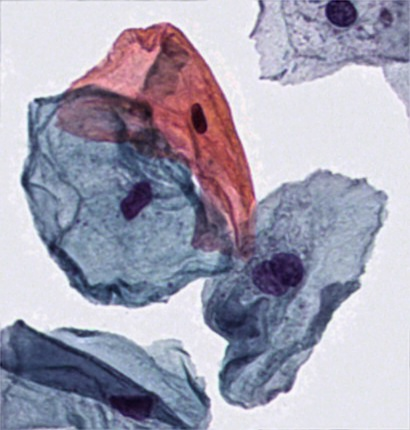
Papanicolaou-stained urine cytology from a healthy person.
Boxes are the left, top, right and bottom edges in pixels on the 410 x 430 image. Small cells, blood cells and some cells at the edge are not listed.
1. Superficial squamous cell: left=53, top=23, right=257, bottom=231
2. Superficial squamous cell: left=21, top=81, right=231, bottom=307
3. Superficial squamous cell: left=201, top=171, right=387, bottom=409
Cells identified: 3 superficial squamous cells.